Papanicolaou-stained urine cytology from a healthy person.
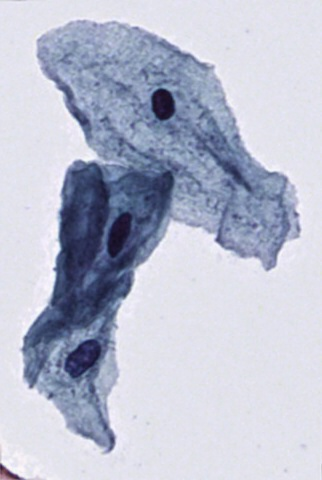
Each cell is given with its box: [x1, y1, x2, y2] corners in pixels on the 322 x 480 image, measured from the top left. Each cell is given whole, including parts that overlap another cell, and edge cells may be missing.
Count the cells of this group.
In this view: 3 superficial squamous cells.
Superficial squamous cells: [35, 20, 301, 270]; [51, 160, 174, 326]; [23, 266, 135, 452]